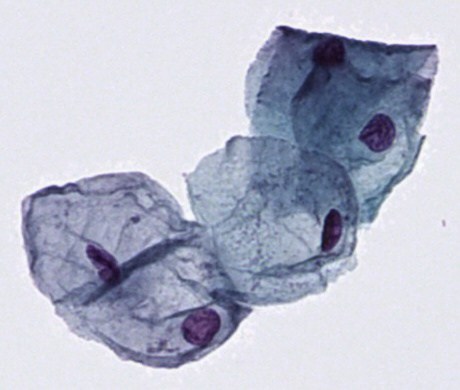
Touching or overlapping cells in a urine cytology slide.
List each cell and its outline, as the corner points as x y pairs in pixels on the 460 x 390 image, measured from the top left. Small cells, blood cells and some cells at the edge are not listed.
Superficial squamous epithelial cell at [277 27 248 69 244 88 244 106 250 119 257 184 264 195 277 205 290 205 319 215 337 217 351 227 368 225 376 219 381 205 393 188 409 176 416 165 424 143 422 127 438 71 438 49 434 45 387 45 378 41 347 39 330 33 309 33 291 27]
Superficial squamous epithelial cell at [202 159 189 175 186 187 193 214 209 232 210 250 214 259 211 278 218 292 252 305 281 305 323 293 337 277 334 270 336 266 349 268 354 265 356 232 359 227 358 201 350 175 331 157 315 151 303 151 273 137 238 135 231 138 220 151]
Superficial squamous epithelial cell at [171 194 149 176 132 171 85 177 66 185 50 185 25 197 22 201 22 237 30 275 38 291 57 305 90 305 104 294 120 287 135 286 143 293 152 290 156 274 188 222]
Superficial squamous epithelial cell at [252 304 223 261 211 232 198 223 184 221 170 238 122 263 109 263 95 282 78 287 55 302 55 309 76 335 82 339 104 343 126 361 136 361 158 369 176 369 200 360 226 343 250 314]
In this view: 4 superficial squamous cells.